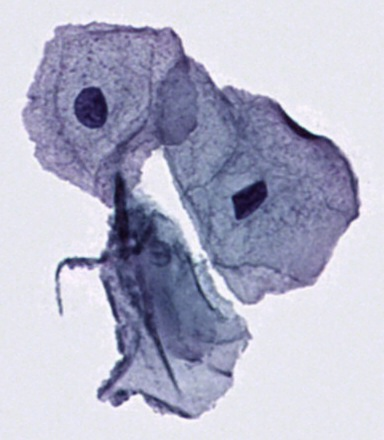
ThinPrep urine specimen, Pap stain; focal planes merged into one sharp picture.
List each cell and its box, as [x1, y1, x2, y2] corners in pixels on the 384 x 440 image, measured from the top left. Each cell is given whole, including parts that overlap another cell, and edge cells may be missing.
Superficial squamous cells: [22, 22, 196, 208]; [152, 58, 360, 304]
Cells identified: 2 superficial squamous cells.